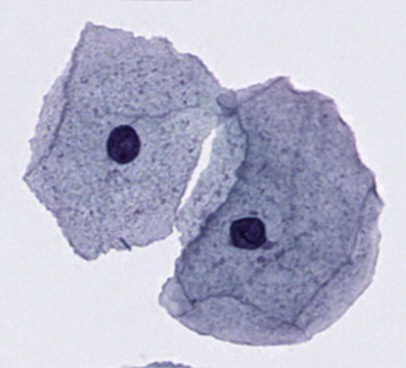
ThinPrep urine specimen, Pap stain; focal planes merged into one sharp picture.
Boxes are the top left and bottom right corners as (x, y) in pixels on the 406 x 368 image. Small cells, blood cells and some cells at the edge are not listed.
1. Superficial squamous cell: (23, 24), (237, 260)
2. Superficial squamous cell: (159, 76), (383, 346)
2 superficial squamous cells.